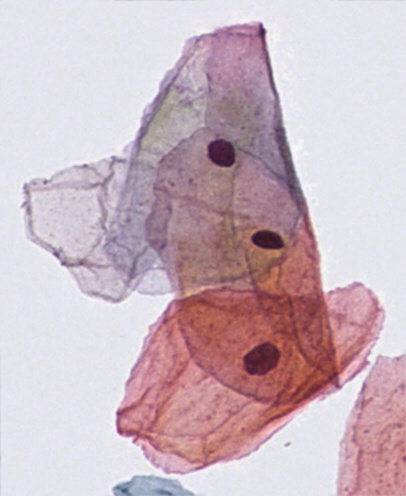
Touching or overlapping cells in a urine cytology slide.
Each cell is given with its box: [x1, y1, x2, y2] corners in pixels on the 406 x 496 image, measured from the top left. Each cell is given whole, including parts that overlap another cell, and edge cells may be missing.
1. Superficial squamous epithelial cell: [22, 48, 226, 304]
2. Superficial squamous epithelial cell: [107, 22, 323, 340]
3. Superficial squamous epithelial cell: [117, 285, 379, 476]
3 superficial squamous cells.